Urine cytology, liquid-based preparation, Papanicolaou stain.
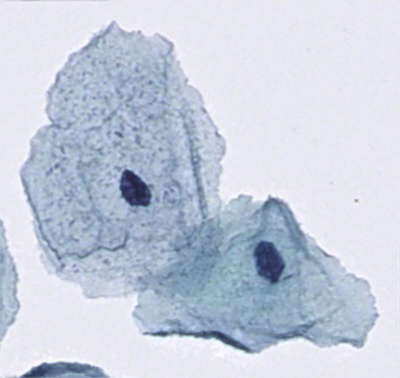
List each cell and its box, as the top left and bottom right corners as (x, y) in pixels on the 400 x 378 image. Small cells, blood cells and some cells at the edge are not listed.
Superficial squamous cells: (20, 23), (230, 299); (132, 195), (378, 353)
Cells identified: 2 superficial squamous cells.